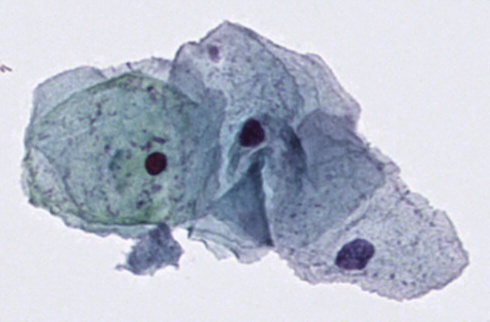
Urine cytology, liquid-based preparation, Papanicolaou stain.
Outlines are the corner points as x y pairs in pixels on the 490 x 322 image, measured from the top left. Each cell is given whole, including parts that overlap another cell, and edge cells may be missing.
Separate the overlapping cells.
Cells identified: 3 superficial squamous cells.
Superficial squamous epithelial cell at [218 100 197 78 175 78 172 66 159 59 128 63 114 69 84 66 45 80 33 93 33 113 23 139 25 155 21 164 21 185 31 205 51 211 69 227 83 229 95 235 139 239 149 229 160 225 167 228 189 225 209 210 221 189 225 151 221 143 221 109]
Superficial squamous epithelial cell at [225 21 201 42 186 43 180 47 173 59 171 73 165 85 161 110 173 134 169 145 173 169 169 182 168 219 173 226 187 225 191 236 207 241 217 254 235 257 243 263 256 263 272 249 281 255 291 252 346 220 387 179 389 171 379 152 357 133 361 111 321 57 315 53 290 51 243 25]
Superficial squamous epithelial cell at [299 132 296 160 276 175 267 209 274 246 299 279 315 285 349 283 393 301 411 301 446 287 468 266 467 251 448 216 433 209 420 195 407 189 394 164 357 134 339 131 325 121 313 121]